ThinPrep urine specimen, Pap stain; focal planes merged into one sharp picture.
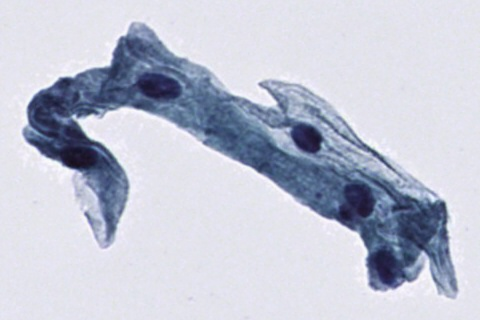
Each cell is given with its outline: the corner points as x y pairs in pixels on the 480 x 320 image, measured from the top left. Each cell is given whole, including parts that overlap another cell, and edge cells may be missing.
1. Superficial squamous cell: [142 73 136 64 130 62 76 72 55 83 42 97 41 103 62 118 101 117 135 102 143 84]
2. Superficial squamous cell: [129 21 119 39 100 103 127 106 154 115 183 135 198 140 208 149 228 159 235 159 241 129 240 115 236 102 223 80 187 51 157 35 148 21]
3. Superficial squamous cell: [206 124 203 139 209 153 217 163 232 173 281 182 312 192 331 190 350 197 392 197 409 203 433 204 440 195 436 188 365 141 333 105 316 98 289 79 266 75 255 82 266 99 276 107 276 110 255 109 235 98 219 107]
4. Superficial squamous cell: [62 78 50 88 38 92 28 107 28 124 23 129 22 136 27 143 44 155 74 170 76 199 92 227 98 246 108 248 115 237 117 224 128 202 130 182 114 154 102 142 88 136 73 119 72 80]
5. Superficial squamous cell: [247 147 245 162 254 172 272 180 311 212 354 232 372 232 400 208 401 190 387 177 346 163 303 160 288 152 266 133 253 138]
6. Superficial squamous cell: [356 197 339 203 335 213 369 253 370 288 374 294 381 296 404 287 415 277 428 251 430 231 419 212 397 199 382 196]
Cells identified: 6 superficial squamous cells.